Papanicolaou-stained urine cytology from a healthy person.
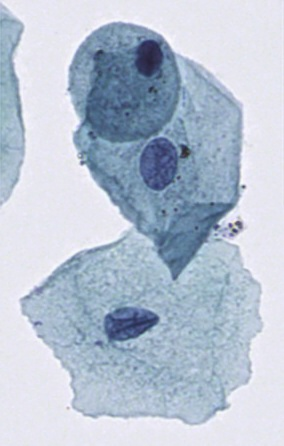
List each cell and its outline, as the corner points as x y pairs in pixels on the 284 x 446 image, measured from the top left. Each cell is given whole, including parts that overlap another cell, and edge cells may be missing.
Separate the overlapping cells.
Cells identified: 3 superficial squamous cells.
Superficial squamous epithelial cell at [110 23 95 31 81 45 72 61 68 89 81 119 101 137 119 143 148 139 163 128 176 108 182 89 178 57 169 44 154 31 129 23]
Superficial squamous epithelial cell at [172 57 168 62 146 71 113 68 94 91 80 116 82 121 72 137 80 160 102 191 111 198 120 213 154 243 159 257 170 273 179 275 204 245 221 218 238 203 244 118 242 105 215 76 189 59]
Superficial squamous epithelial cell at [217 208 193 207 168 228 151 233 136 227 128 229 108 245 72 255 50 277 23 297 20 302 21 311 34 332 70 373 72 407 86 417 170 417 190 425 202 425 218 411 224 411 230 402 231 393 250 380 250 345 264 326 260 314 262 289 246 271 237 246 211 235 220 217]